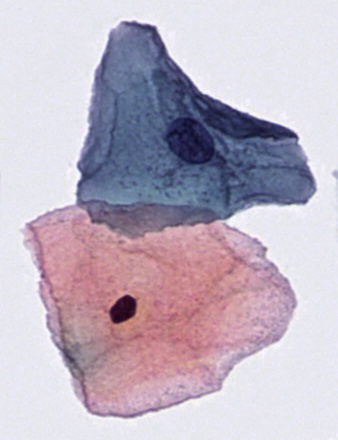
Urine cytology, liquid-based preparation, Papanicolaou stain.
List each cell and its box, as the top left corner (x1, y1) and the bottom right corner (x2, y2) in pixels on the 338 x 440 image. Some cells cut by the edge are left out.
Superficial squamous cells: x1=77, y1=20, x2=317, y2=238; x1=22, y1=200, x2=295, y2=420
Cells identified: 2 superficial squamous cells.